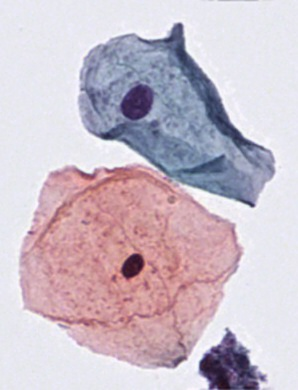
Papanicolaou-stained urine cytology from a healthy person.
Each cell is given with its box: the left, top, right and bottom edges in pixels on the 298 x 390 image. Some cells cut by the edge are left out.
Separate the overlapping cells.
2 superficial squamous cells.
Superficial squamous cells: left=79, top=23, right=275, bottom=205; left=19, top=163, right=243, bottom=369